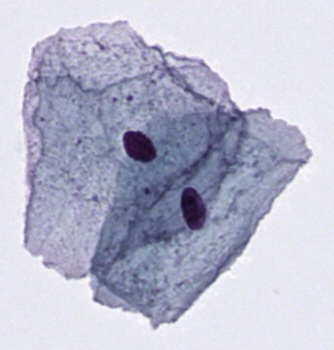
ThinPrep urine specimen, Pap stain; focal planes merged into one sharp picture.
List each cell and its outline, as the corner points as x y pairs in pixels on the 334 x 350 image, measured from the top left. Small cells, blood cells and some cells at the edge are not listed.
Superficial squamous cell at [123 21 93 23 53 33 33 47 27 71 27 83 23 92 23 124 27 144 27 204 23 243 45 266 66 279 83 279 93 269 107 267 139 245 161 241 172 232 195 225 223 190 230 171 241 156 245 139 245 119 231 103 229 90 219 75 197 57 164 53 154 45 145 43]
Superficial squamous cell at [267 109 259 107 239 113 235 109 201 107 184 115 159 116 133 137 130 161 119 179 115 201 101 226 91 257 91 289 97 304 141 313 152 326 160 327 179 319 199 295 234 264 281 191 291 183 299 169 310 162 313 155 300 130 275 118]
Cells identified: 2 superficial squamous cells.